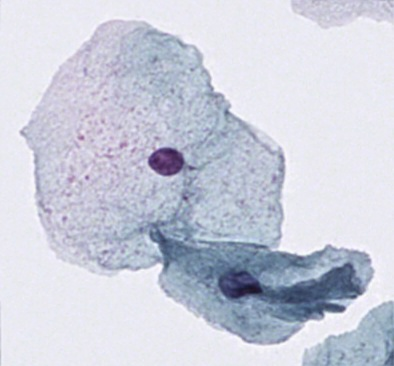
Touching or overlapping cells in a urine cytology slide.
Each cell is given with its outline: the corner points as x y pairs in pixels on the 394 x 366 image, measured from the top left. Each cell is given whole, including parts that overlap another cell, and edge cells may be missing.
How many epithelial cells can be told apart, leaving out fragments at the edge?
Cells identified: 2 superficial squamous cells.
Superficial squamous epithelial cell at [103 23 88 42 62 64 44 98 21 131 33 149 35 204 47 242 56 256 98 275 115 275 121 271 145 269 159 263 177 261 196 253 209 253 232 268 244 267 263 253 276 249 281 241 283 223 281 193 285 179 285 157 281 147 264 132 233 115 227 99 216 91 211 82 211 75 203 65 199 49 169 33 153 29 142 21]
Superficial squamous epithelial cell at [159 236 163 253 163 269 159 274 162 291 205 319 213 328 229 331 253 345 281 345 290 340 308 321 321 319 326 315 345 313 348 303 366 292 373 277 373 265 369 255 355 249 327 247 311 255 296 255 241 241 186 243 163 234]